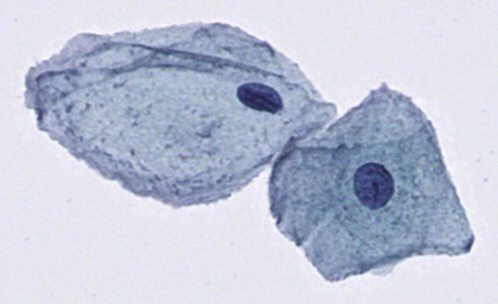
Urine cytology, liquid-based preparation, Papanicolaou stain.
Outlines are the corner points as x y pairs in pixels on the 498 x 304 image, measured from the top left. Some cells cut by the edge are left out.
- [32 67 27 74 24 99 28 107 36 112 37 125 41 130 105 179 117 180 135 195 155 198 174 208 209 204 229 197 281 158 295 156 316 146 329 124 337 118 337 107 322 99 317 88 298 65 277 52 271 44 223 22 191 22 133 32 123 30 107 36 83 32 66 43 65 48 57 55]: superficial squamous cell
- [385 85 374 89 358 106 321 132 293 140 269 170 269 208 278 231 301 246 307 260 329 282 341 282 358 274 383 276 411 256 463 255 471 250 475 240 443 162 438 138 431 122 411 98]: superficial squamous cell
2 superficial squamous cells.